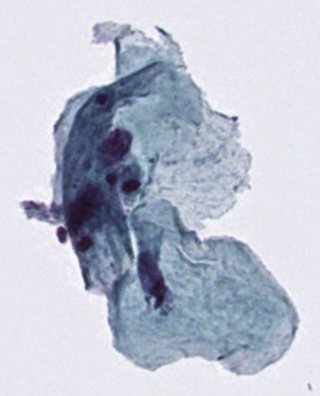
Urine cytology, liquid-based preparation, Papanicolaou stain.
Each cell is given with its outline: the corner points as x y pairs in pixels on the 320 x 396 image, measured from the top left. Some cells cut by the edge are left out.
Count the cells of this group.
Cells identified: 2 superficial squamous cells.
Superficial squamous epithelial cell at [131 24 103 25 93 35 94 42 99 45 111 45 115 49 117 78 89 89 56 118 53 196 45 203 23 203 28 219 41 221 49 227 57 224 67 226 88 291 106 296 113 307 118 302 123 285 133 273 134 260 139 250 149 248 165 251 192 243 202 222 217 220 233 211 236 197 248 191 247 178 251 172 249 154 241 147 238 120 210 109 188 70 176 38 169 32 163 31 163 34 157 28 160 42 153 43 141 29]
Superficial squamous epithelial cell at [137 207 128 218 138 247 134 268 114 283 108 294 108 326 112 331 112 342 119 353 144 370 155 370 182 358 196 356 222 364 232 374 253 376 280 359 290 348 300 321 296 306 262 260 244 243 231 236 218 234 203 240 194 230 184 226 178 210 167 202 152 200]